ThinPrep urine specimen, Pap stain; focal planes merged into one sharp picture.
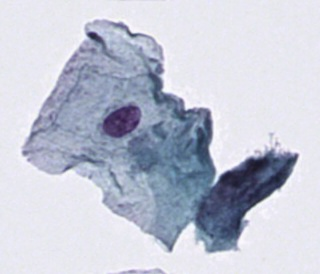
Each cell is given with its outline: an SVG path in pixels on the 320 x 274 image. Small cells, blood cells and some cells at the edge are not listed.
- d="M96 19L84 26L86 36L65 65L57 85L41 107L22 147V153L31 164L46 173L56 175L64 171H76L102 189L104 203L110 211L134 222L157 238L165 250L172 251L180 233L193 220L214 183L216 167L210 156V143L214 135L212 115L206 107L188 109L179 96L163 92L164 56L160 45L150 35L131 31L120 21Z": superficial squamous cell
- d="M295 153L274 150L258 154L223 173L203 194L196 205L194 225L205 250L210 253H223L237 246L246 227V215L252 207L283 186L298 163Z": superficial squamous cell
Cells identified: 2 superficial squamous cells.